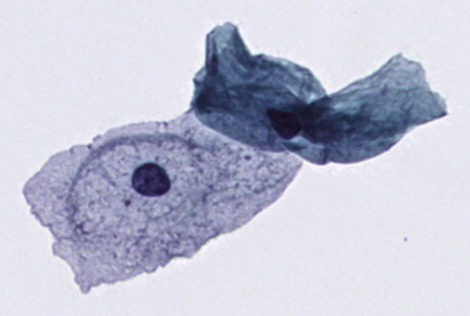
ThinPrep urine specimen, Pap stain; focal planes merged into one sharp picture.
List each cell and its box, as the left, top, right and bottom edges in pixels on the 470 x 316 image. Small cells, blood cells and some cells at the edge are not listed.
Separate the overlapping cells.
In this view: 3 superficial squamous cells.
Superficial squamous epithelial cell at left=191, top=22, right=333, bottom=164
Superficial squamous epithelial cell at left=293, top=54, right=447, bottom=164
Superficial squamous epithelial cell at left=23, top=94, right=303, bottom=292